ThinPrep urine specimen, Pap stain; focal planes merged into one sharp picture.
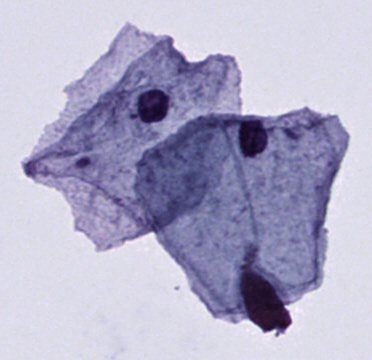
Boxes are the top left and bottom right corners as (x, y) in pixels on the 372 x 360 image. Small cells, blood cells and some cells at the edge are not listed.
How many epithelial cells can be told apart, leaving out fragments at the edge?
In this view: 2 superficial squamous cells.
- (22, 24), (242, 252): superficial squamous cell
- (134, 108), (350, 324): superficial squamous cell